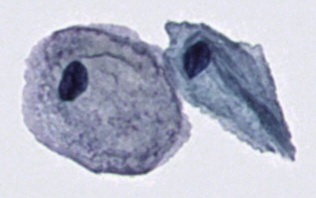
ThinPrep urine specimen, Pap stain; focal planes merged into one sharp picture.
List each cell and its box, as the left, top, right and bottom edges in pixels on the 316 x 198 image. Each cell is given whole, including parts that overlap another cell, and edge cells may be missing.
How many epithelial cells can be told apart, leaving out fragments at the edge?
2 superficial squamous cells.
- left=162, top=21, right=296, bottom=161: superficial squamous cell
- left=22, top=23, right=192, bottom=175: superficial squamous cell